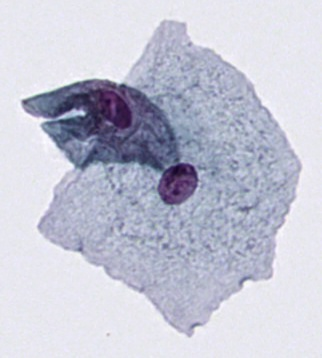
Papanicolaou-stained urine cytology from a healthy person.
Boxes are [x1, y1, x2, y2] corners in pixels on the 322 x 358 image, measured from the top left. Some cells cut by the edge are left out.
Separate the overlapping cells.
Cells identified: 2 superficial squamous cells.
- [21, 79, 181, 171]: superficial squamous epithelial cell
- [37, 21, 301, 335]: superficial squamous epithelial cell